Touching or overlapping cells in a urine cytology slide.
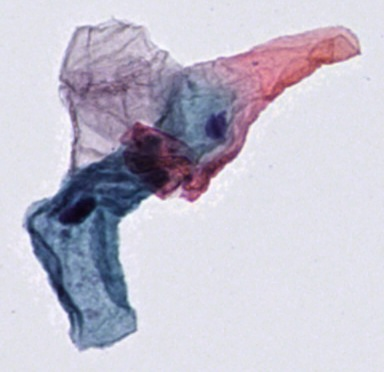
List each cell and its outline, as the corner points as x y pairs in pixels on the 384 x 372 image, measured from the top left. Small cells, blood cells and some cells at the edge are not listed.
1. Superficial squamous epithelial cell: [357 36 344 25 271 39 251 48 245 54 217 57 179 70 166 106 155 120 153 128 165 140 166 149 171 154 171 168 182 174 181 199 194 202 207 192 211 179 216 179 227 164 238 157 250 128 258 121 261 113 287 88 305 82 324 64 341 63 359 56 361 45]
2. Superficial squamous epithelial cell: [150 146 128 146 101 162 70 171 57 195 38 200 26 208 24 228 30 235 33 254 48 272 50 286 70 320 70 339 78 350 110 347 133 334 138 328 138 316 128 302 126 278 120 261 120 224 123 218 135 211 149 195 162 195 163 192 172 190 174 184 159 154]
Cells identified: 2 superficial squamous cells.